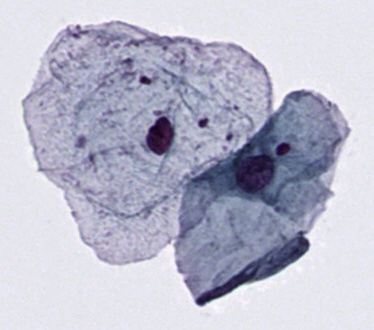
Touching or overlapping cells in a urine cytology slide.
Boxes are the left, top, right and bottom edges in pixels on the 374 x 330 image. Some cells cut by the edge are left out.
Superficial squamous cells: left=23, top=21, right=275, bottom=265; left=173, top=89, right=349, bottom=305
In this view: 2 superficial squamous cells.